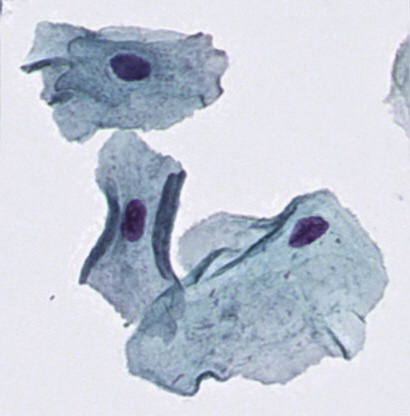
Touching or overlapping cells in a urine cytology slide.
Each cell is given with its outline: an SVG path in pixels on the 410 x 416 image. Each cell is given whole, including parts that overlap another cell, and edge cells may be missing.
- d="M19 69L24 74H41L43 76L41 96L43 102L50 106L57 128L67 139L85 142L96 131L109 128H169L202 108L211 106L223 94L221 78L226 72L229 58L224 51L214 46L212 36L205 32L181 34L171 30H149L135 26H109L103 30H87L72 24L40 22L35 30V42L28 59Z": superficial squamous cell
- d="M119 130L105 140L99 151L95 181L107 198V222L101 238L80 270L79 282L99 292L126 323L155 326L162 333L171 334L185 308V292L171 266V240L181 204L185 170L174 157L155 151L137 133Z": superficial squamous cell
- d="M383 254L354 215L325 188L295 197L278 216H244L229 212L209 215L189 227L179 237L177 262L183 275L162 290L141 315L135 332L125 347L127 370L130 374L175 395L193 396L206 378L229 380L234 376H241L273 386L294 379L309 366L326 358L351 360L363 348L367 334L365 318L377 306L387 287Z": superficial squamous cell
Cells identified: 3 superficial squamous cells.